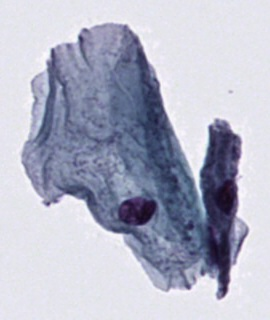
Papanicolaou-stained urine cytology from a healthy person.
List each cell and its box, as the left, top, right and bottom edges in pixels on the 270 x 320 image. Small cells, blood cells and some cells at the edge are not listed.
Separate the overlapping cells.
In this view: 2 superficial squamous cells.
- left=21, top=24, right=231, bottom=298: superficial squamous cell
- left=201, top=118, right=249, bottom=283: superficial squamous cell